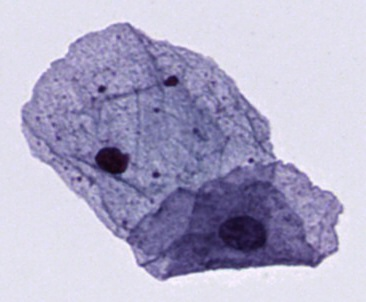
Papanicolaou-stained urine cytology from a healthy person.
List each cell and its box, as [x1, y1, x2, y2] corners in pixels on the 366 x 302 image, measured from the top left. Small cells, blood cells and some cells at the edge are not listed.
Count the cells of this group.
Cells identified: 2 superficial squamous cells.
Superficial squamous epithelial cell at [21, 23, 275, 262]
Superficial squamous epithelial cell at [129, 163, 343, 281]